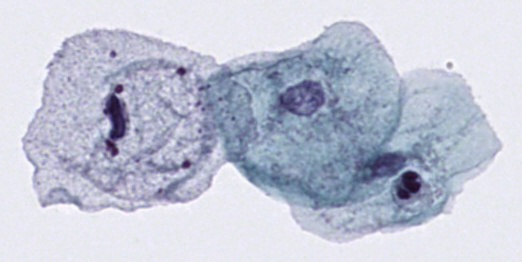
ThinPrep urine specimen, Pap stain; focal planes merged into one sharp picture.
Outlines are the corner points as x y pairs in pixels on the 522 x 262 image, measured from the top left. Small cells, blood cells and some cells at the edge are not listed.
1. Superficial squamous epithelial cell: [358 21 338 21 313 41 287 51 261 51 235 58 214 68 202 85 201 107 204 121 218 142 224 158 265 194 292 207 328 209 349 205 361 196 371 182 385 176 384 167 389 149 403 123 405 88 391 57 379 39 367 26]
2. Superficial squamous epithelial cell: [66 40 47 67 41 107 23 138 23 150 35 166 33 186 42 205 71 203 88 213 109 207 132 213 154 205 187 203 211 187 213 178 225 161 237 162 251 147 257 133 257 119 249 95 230 70 219 66 211 56 125 29 89 29]
3. Superficial squamous epithelial cell: [479 99 454 71 440 64 422 63 393 70 374 81 368 87 364 100 355 108 347 111 314 112 278 130 263 150 262 158 276 179 299 232 318 232 340 244 348 244 367 236 397 236 427 226 436 216 452 214 465 190 497 163 503 152 502 138 488 121]
In this view: 3 superficial squamous cells.